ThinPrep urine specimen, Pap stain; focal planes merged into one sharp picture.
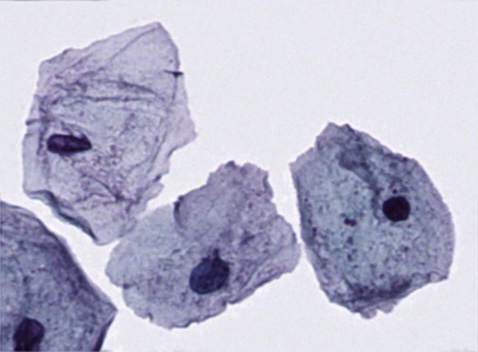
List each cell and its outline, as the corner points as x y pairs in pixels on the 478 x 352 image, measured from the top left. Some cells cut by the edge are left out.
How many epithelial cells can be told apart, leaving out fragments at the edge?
3 superficial squamous cells.
1. Superficial squamous cell: [157 22 98 40 87 48 69 48 39 66 39 82 21 143 23 192 31 200 43 203 57 218 76 226 102 246 113 243 132 229 148 202 160 192 161 180 169 169 172 153 190 143 195 136 195 128 187 108 185 78 179 66 179 54 166 29]
2. Superficial squamous cell: [329 124 316 138 313 148 302 153 291 165 291 177 301 220 301 237 317 280 330 301 369 320 379 313 391 311 413 291 446 279 455 250 455 228 451 212 419 163 389 151 369 134 345 124]
3. Superficial squamous cell: [264 169 253 164 227 162 216 169 204 185 183 194 171 206 161 206 146 213 117 242 105 266 105 275 110 283 121 290 123 300 131 310 155 325 180 330 219 315 229 304 249 298 256 289 297 266 301 256 299 241 291 224 282 217 273 202 272 186]